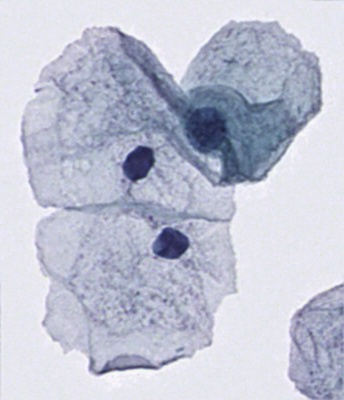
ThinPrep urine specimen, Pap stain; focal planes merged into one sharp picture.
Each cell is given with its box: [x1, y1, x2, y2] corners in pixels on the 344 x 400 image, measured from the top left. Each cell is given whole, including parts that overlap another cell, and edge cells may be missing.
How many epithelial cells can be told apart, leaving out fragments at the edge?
3 superficial squamous cells.
- [170, 20, 322, 186]: superficial squamous epithelial cell
- [20, 24, 242, 223]: superficial squamous epithelial cell
- [36, 200, 238, 376]: superficial squamous epithelial cell